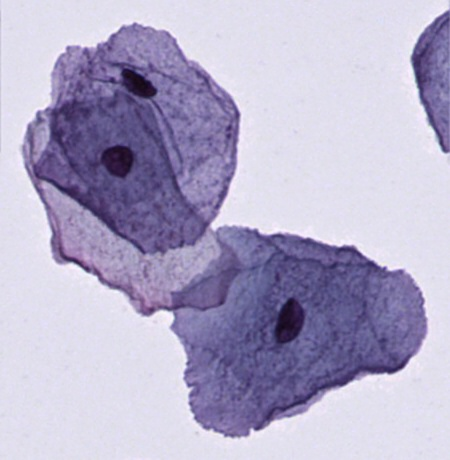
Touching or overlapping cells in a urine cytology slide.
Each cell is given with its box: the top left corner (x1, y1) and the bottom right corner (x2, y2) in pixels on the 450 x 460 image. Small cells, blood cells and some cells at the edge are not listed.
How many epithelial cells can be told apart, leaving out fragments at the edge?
In this view: 3 superficial squamous cells.
Superficial squamous cells: x1=45, y1=24, x2=241, y2=252; x1=23, y1=91, x2=247, y2=313; x1=171, y1=226, x2=427, y2=438